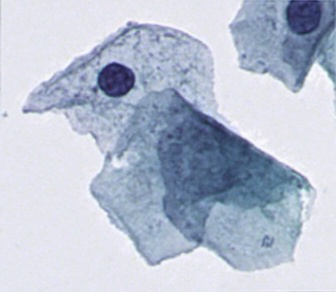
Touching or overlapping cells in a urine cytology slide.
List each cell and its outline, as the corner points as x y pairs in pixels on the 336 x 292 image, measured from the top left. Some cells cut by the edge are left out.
- [26 99 26 112 64 112 74 132 92 137 108 158 119 158 139 166 156 166 170 183 185 186 201 196 214 195 213 190 202 182 186 181 179 163 180 152 201 141 216 113 212 84 214 64 208 46 176 28 131 22 34 89]: superficial squamous cell
- [147 97 132 116 118 144 116 154 123 164 118 166 108 162 90 186 96 202 103 207 115 227 127 233 145 262 154 266 172 256 190 252 197 246 210 249 231 267 243 272 255 272 290 262 304 222 304 204 316 194 309 181 296 170 231 131 216 118 200 112 183 98 163 92]: superficial squamous cell
In this view: 2 superficial squamous cells.